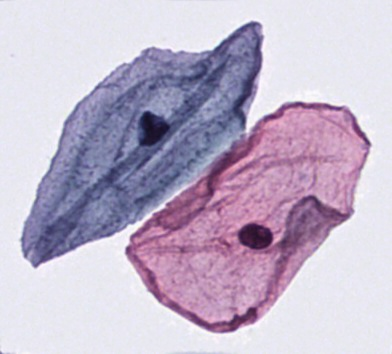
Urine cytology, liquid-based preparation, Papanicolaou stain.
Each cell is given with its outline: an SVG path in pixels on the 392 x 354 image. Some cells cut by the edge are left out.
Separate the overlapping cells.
Cells identified: 2 superficial squamous cells.
Superficial squamous cell at d="M261 24L256 21L246 23L219 47L208 53H176L158 47L146 48L131 62L115 68L89 96L77 104L62 127L58 149L47 174L40 181L34 206L24 225L22 253L30 265H42L78 245L114 235L158 209L179 191L191 189L192 198L175 206L172 226L186 222L201 210L215 189L224 165L241 151L244 145L246 115L256 96L258 75L262 66L264 31Z"
Superficial squamous cell at d="M348 108L328 103L290 101L268 116L257 120L249 132L230 143L208 165L196 183L168 201L133 232L126 248V259L136 269L142 283L166 309L178 313L205 331L234 333L258 322L274 307L304 261L323 244L334 227L350 218L354 212V191L372 148L370 140Z"